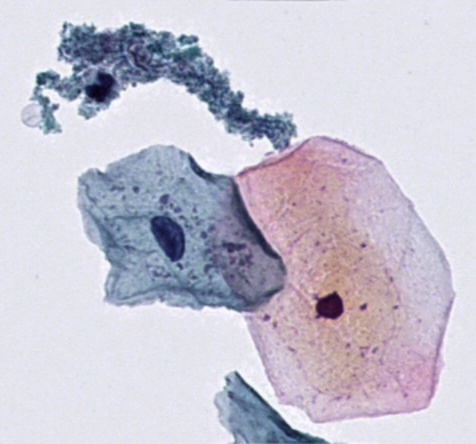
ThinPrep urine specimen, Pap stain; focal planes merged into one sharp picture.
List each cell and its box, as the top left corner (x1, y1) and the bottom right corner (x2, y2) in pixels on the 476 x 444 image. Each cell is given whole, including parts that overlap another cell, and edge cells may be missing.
Superficial squamous cells: x1=76, y1=144, x2=288, y2=314; x1=210, y1=136, x2=454, y2=424
2 superficial squamous cells.